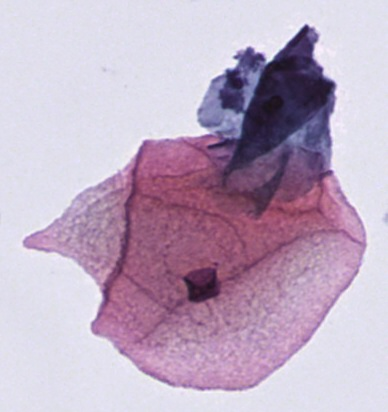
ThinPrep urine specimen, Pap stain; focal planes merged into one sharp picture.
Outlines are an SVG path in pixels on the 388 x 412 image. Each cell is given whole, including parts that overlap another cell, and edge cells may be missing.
- d="M308 22L299 26L257 81L240 138L225 170L223 184L229 198L243 210L267 211L304 205L315 198L330 175L332 121L339 103V90L319 65L317 46L321 32Z": superficial squamous cell
- d="M144 141L130 166L123 172L126 191L122 200V234L114 263L100 281L102 303L90 326L94 336L109 340L118 352L144 373L170 386L242 392L267 379L310 340L340 294L349 287L360 270L366 251V230L356 210L342 194L335 173L320 166L302 150L290 146L261 148L248 142L227 146L209 138L186 136Z": superficial squamous cell
2 superficial squamous cells.